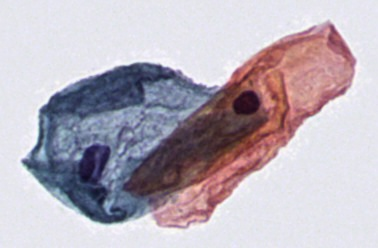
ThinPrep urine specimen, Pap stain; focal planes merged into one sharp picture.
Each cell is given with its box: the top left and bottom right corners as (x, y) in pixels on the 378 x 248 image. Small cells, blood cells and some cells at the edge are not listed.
1. Superficial squamous cell: (125, 22), (356, 230)
2. Superficial squamous cell: (23, 64), (231, 224)
2 superficial squamous cells.